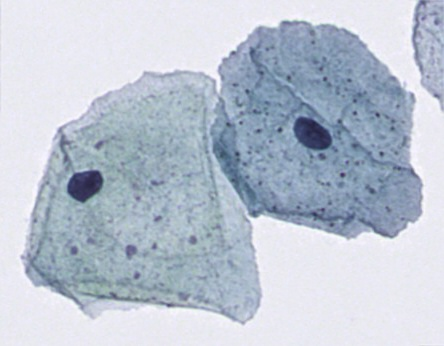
ThinPrep urine specimen, Pap stain; focal planes merged into one sharp picture.
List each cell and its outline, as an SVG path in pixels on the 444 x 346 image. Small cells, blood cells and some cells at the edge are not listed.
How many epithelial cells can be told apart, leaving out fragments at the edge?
In this view: 2 superficial squamous cells.
- d="M251 32L220 63V109L212 126L214 155L249 213L255 217L270 215L278 220L314 227L346 239L368 231L389 239L396 237L422 214V181L410 165L412 115L416 104L414 93L404 88L354 33L328 23L310 25L305 21H283L275 27H259Z": superficial squamous epithelial cell
- d="M208 74L184 70L170 73L146 71L134 83L98 98L82 117L68 122L56 131L38 188L22 253L25 273L32 283L72 299L92 319L100 317L107 309H131L138 305L206 309L240 323H248L256 315L262 290L252 242V197L240 167L237 131L224 111L215 81Z": superficial squamous epithelial cell